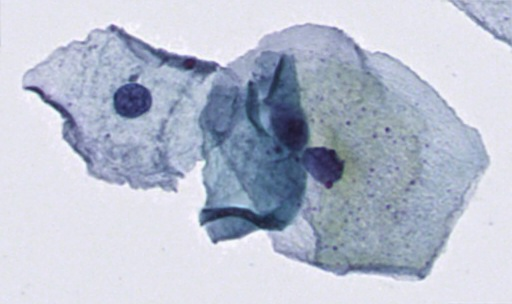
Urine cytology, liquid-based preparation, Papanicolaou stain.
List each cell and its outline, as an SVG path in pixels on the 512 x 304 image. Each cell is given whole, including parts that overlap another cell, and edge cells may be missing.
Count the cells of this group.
Cells identified: 3 superficial squamous cells.
1. Superficial squamous cell: d="M22 76L20 84L23 89L37 95L44 104L61 115L64 120L62 138L74 152L79 153L92 178L111 184H124L136 190H174L181 176L189 173L227 135L242 116L246 106V90L243 85L218 64L153 48L129 35L120 26L114 25L92 30L86 39L56 49L44 62Z"
2. Superficial squamous cell: d="M289 51H263L247 78L215 88L208 97L205 109V135L214 241L235 242L281 230L295 219L306 199L311 177L309 115L295 71V58Z"
3. Superficial squamous cell: d="M266 35L252 52L222 68L208 104L200 115V126L208 143L202 172L207 199L205 207L200 211V224L208 230L233 224L236 236L260 228L269 234L271 244L278 254L333 274H374L405 282H417L426 277L446 247L454 225L464 214L479 180L490 165L481 135L464 124L432 87L402 62L389 54L364 51L348 35L332 26L302 24Z"